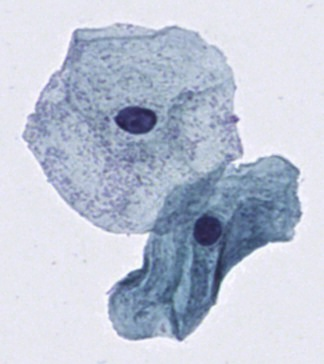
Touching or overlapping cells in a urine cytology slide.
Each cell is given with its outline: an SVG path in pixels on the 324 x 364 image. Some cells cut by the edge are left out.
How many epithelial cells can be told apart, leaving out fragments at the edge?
2 superficial squamous cells.
1. Superficial squamous cell: d="M77 29L70 39L65 62L52 75L30 114L22 135L40 162L46 178L66 203L104 231L114 234H147L191 225L207 208L221 175L244 156L242 142L238 137V116L232 104L236 88L234 74L224 54L217 47L203 41L196 32L178 26L150 30L122 22L105 28Z"
2. Superficial squamous cell: d="M297 167L282 156H266L253 162L199 174L177 185L166 196L156 216L152 232L144 244L142 267L116 282L108 292V314L117 333L126 340H184L190 336L215 304L220 284L232 268L258 248L272 242H288L293 238L302 218V206L298 198L300 172Z"